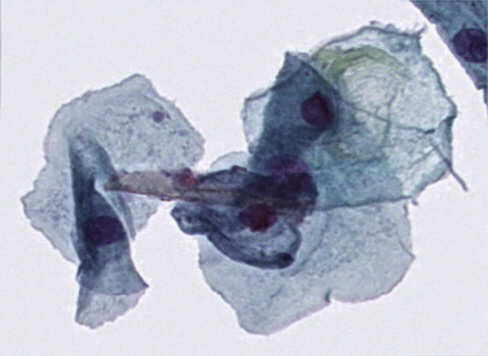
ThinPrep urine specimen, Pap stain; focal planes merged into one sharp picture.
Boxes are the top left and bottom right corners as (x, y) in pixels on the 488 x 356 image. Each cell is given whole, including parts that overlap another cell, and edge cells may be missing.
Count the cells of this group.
In this view: 4 superficial squamous cells.
Superficial squamous cells: (241, 23), (459, 212); (22, 74), (204, 328); (197, 49), (417, 337); (169, 151), (318, 271)